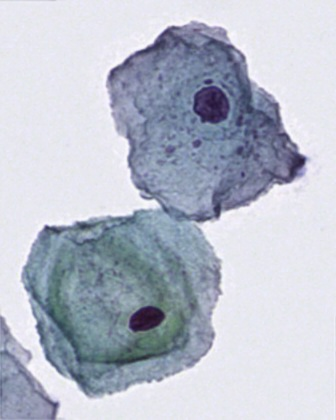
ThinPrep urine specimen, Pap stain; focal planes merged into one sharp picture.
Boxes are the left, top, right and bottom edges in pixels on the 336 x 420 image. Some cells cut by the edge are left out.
Superficial squamous epithelial cell at left=106, top=22, right=306, bottom=222
Superficial squamous epithelial cell at left=20, top=210, right=222, bottom=398
2 superficial squamous cells.